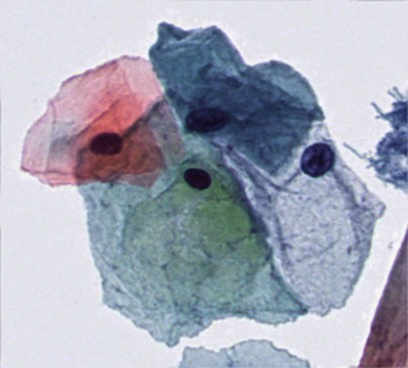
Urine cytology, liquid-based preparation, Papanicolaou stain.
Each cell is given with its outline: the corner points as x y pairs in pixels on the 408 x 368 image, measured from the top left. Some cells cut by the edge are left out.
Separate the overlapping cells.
4 superficial squamous cells.
Superficial squamous cell at [162 23 158 28 158 40 148 56 163 84 166 98 186 134 201 138 218 150 233 152 271 174 295 161 308 144 314 128 325 121 325 114 308 82 284 62 246 65 228 36 214 26 182 30 175 25]
Superficial squamous cell at [149 63 140 56 119 56 64 81 41 117 26 133 22 144 20 168 42 183 55 188 72 184 82 186 92 182 141 182 144 172 154 168 159 159 157 119 160 114 170 112 169 106 162 100 162 88]
Superficial squamous cell at [277 100 257 109 224 141 224 173 252 230 264 266 276 285 305 312 316 317 328 317 337 314 346 304 372 254 385 202 359 175 337 136 329 130 315 109 299 100]
Superficial squamous cell at [79 149 74 160 74 182 86 204 90 246 102 277 102 298 106 305 142 327 158 342 168 346 176 346 184 337 203 331 218 318 238 316 263 324 285 324 307 312 301 299 272 262 265 216 250 198 239 174 221 158 191 143 183 134 175 114 164 99 151 105 128 129 122 132 101 132]